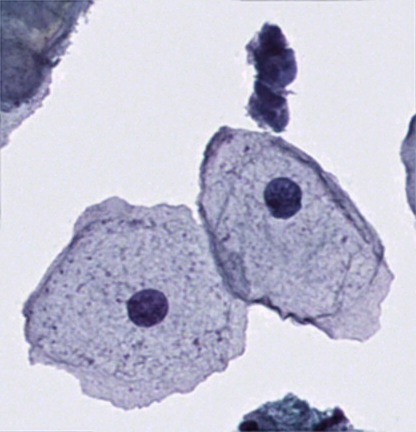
Urine cytology, liquid-based preparation, Papanicolaou stain.
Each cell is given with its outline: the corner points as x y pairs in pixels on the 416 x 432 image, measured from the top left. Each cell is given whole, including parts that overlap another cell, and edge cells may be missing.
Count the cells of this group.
Cells identified: 2 superficial squamous cells.
Superficial squamous cell at [220 129 209 140 200 164 200 191 196 200 196 214 210 238 214 264 229 293 248 304 266 305 280 318 294 324 311 324 334 340 364 342 373 337 380 328 380 306 394 278 385 262 384 246 377 232 338 186 336 178 296 147 266 132 250 132 230 126]
Superficial squamous cell at [113 196 92 205 76 220 71 240 50 264 22 306 26 321 24 336 30 344 28 359 32 364 56 366 76 376 87 396 107 400 123 410 139 410 172 394 190 393 204 379 215 372 222 372 231 361 245 352 248 304 252 302 254 294 240 254 213 237 196 221 188 206 136 206 126 202 124 198]